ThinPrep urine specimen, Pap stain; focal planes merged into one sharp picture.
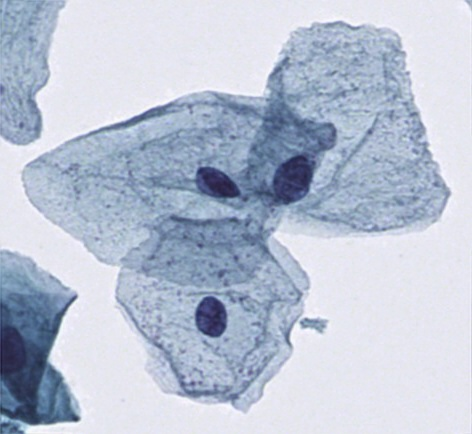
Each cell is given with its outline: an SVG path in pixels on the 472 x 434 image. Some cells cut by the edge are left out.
- d="M296 29L284 45L266 83V111L262 126L250 148L243 175L245 185L260 201L276 211L278 228L286 235L330 239L351 235L412 233L432 225L442 215L450 190L432 157L428 135L414 103L408 63L400 37L385 27L352 26L342 21L314 23Z": superficial squamous epithelial cell
- d="M334 132L324 123L299 116L292 105L282 99L201 91L166 105L152 107L127 121L102 127L62 143L29 162L22 172V183L27 197L39 212L82 242L102 262L148 273L169 283L204 291H217L249 279L264 263L266 244L281 223L282 210L303 198L311 189L322 161L334 143Z": superficial squamous epithelial cell
- d="M171 215L160 221L147 239L124 257L114 288L118 308L144 340L146 371L164 393L182 395L199 403H230L240 411H248L261 397L266 383L282 369L294 351L290 333L304 311V298L310 287V279L294 255L274 237L254 231L232 219Z": superficial squamous epithelial cell
In this view: 3 superficial squamous cells.